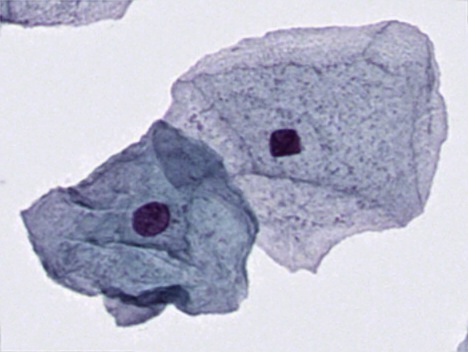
Urine cytology, liquid-based preparation, Papanicolaou stain.
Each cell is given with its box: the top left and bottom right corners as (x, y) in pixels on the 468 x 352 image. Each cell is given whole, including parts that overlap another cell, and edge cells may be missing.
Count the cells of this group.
In this view: 2 superficial squamous cells.
- (147, 20), (448, 272): superficial squamous cell
- (22, 120), (258, 326): superficial squamous cell